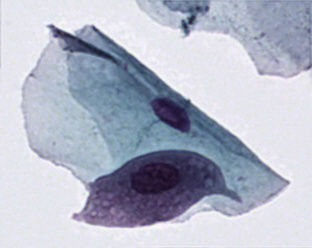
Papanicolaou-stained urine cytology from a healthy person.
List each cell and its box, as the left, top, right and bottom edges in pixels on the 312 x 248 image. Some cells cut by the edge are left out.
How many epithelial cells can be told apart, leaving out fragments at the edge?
2 superficial squamous cells.
Superficial squamous cells: left=22, top=25, right=288, bottom=226; left=76, top=150, right=246, bottom=228